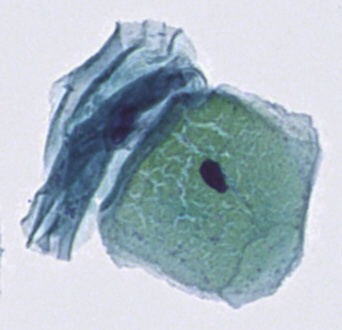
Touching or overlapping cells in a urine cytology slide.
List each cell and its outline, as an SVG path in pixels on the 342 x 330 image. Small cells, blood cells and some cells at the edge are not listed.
Superficial squamous cell at d="M183 26L159 17L124 18L115 24L94 57L59 78L49 89L50 111L44 140L43 171L37 194L19 225V232L28 246L48 261L71 264L85 258L97 241L111 210L154 170L188 116L202 103L214 100V84L206 73L200 49Z"
Superficial squamous cell at d="M185 87L157 109L146 131L131 147L114 184L97 209V222L101 241L112 262L119 267H140L153 277H159L193 296L210 301H225L233 307H241L273 294L303 259L309 198L321 163L319 137L313 119L307 114L287 112L279 104L265 101L257 95L242 93L231 85H220L213 91Z"
2 superficial squamous cells.